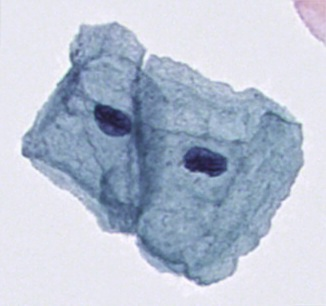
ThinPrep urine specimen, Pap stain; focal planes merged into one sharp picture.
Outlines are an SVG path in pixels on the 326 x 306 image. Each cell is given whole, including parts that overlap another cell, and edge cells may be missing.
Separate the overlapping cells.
In this view: 2 superficial squamous cells.
- d="M83 25L69 49L71 69L59 81L49 101L38 112L34 125L21 139V152L33 167L49 177L55 185L73 193L96 216L102 230L107 233L132 235L138 229L147 209L161 193L165 163V101L156 82L143 69L145 50L132 32L118 23Z": superficial squamous cell
- d="M149 57L133 90L135 141L141 163V215L135 233L137 247L147 263L157 271L180 275L198 285H212L237 271L239 257L253 251L270 231L274 213L287 199L295 177L303 166V128L285 107L276 104L257 89L235 91L221 81L208 80L186 64L169 57Z": superficial squamous cell